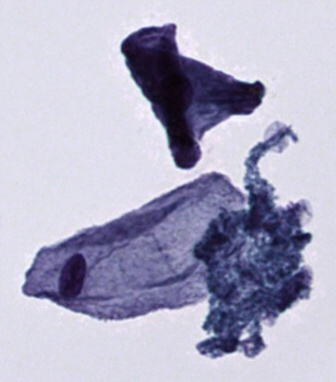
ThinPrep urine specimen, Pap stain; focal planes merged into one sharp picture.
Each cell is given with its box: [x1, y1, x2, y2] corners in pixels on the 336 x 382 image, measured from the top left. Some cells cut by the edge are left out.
1. Superficial squamous epithelial cell: [120, 23, 266, 171]
2. Superficial squamous epithelial cell: [22, 173, 246, 321]
2 superficial squamous cells.